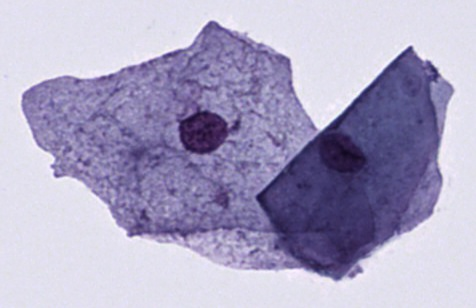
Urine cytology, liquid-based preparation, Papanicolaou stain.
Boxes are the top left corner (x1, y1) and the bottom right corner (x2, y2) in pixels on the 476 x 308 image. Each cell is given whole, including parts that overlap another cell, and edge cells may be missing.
Superficial squamous epithelial cell at x1=22, y1=22, x2=368, y2=270
Superficial squamous epithelial cell at x1=258, y1=48, x2=454, y2=280
Cells identified: 2 superficial squamous cells.